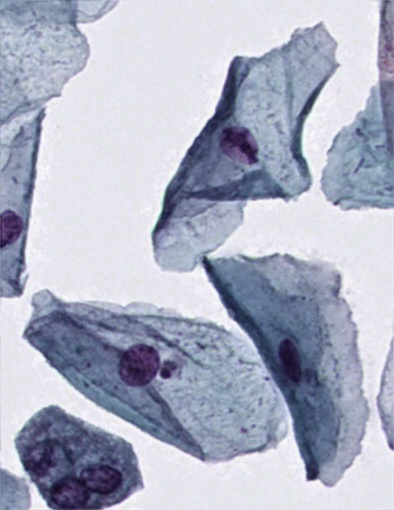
ThinPrep urine specimen, Pap stain; focal planes merged into one sharp picture.
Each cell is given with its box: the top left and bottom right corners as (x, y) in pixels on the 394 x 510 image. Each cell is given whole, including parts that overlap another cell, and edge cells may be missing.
- (151, 23), (337, 273): superficial squamous epithelial cell
- (23, 291), (289, 463): superficial squamous epithelial cell
- (203, 255), (373, 487): superficial squamous epithelial cell
- (15, 405), (143, 509): superficial squamous epithelial cell
Cells identified: 4 superficial squamous cells.